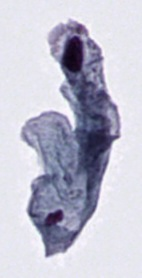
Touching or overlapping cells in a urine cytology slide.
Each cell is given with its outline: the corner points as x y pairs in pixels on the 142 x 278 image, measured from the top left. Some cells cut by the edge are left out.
- [67 21 49 34 48 43 49 52 58 58 64 72 60 91 76 122 75 140 80 150 79 176 88 171 102 152 114 144 120 136 122 124 117 108 107 96 101 48 90 39 86 28 74 21]: superficial squamous epithelial cell
- [47 111 29 119 19 135 22 142 37 151 41 172 31 185 27 214 43 237 45 255 56 257 74 244 96 209 101 181 109 161 112 138 98 129 74 129 63 114]: superficial squamous epithelial cell
In this view: 2 superficial squamous cells.